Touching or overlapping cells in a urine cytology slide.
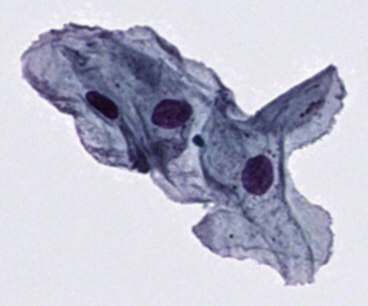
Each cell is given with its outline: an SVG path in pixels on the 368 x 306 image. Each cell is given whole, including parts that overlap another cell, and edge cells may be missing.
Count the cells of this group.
Cells identified: 3 superficial squamous cells.
- d="M40 35L34 46L22 55V77L51 105L71 116L87 155L107 169H135L142 174L154 169L173 184L167 176V163L187 148L188 130L195 112L179 92L167 69L158 61L119 42L105 31L84 23L65 24L52 33Z": superficial squamous epithelial cell
- d="M60 48L80 85L123 138L132 168L137 173L146 175L171 199L187 205L215 203L238 206L257 188L261 181V157L266 149L263 126L252 114L230 100L213 69L184 57L172 43L141 23L122 30H102L88 38L80 48Z": superficial squamous epithelial cell
- d="M335 65L293 85L249 119L238 120L228 116L227 108L234 107L235 94L230 88L220 90L212 116L201 134L202 167L215 192L216 202L205 220L194 228L195 235L220 257L248 260L277 270L288 288L313 285L318 273L329 264L334 253V217L320 205L309 202L296 189L290 157L294 151L315 145L335 128L337 116L345 108L347 86Z": superficial squamous epithelial cell